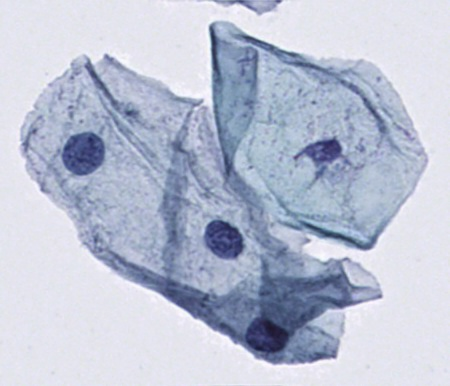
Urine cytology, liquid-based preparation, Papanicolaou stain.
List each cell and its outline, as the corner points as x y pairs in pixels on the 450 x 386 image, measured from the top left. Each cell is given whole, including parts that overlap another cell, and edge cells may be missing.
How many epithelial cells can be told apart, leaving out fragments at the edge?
In this view: 4 superficial squamous cells.
1. Superficial squamous cell: [213 22 209 29 213 63 211 96 217 144 227 185 246 202 259 208 271 225 289 225 307 235 362 251 373 249 379 235 413 192 427 166 426 151 393 85 368 61 331 57 315 59 277 49 269 43 253 39 233 23]
2. Superficial squamous cell: [76 56 67 68 44 85 23 120 19 150 26 175 67 218 78 248 87 258 134 286 156 292 172 290 185 233 189 159 194 132 203 113 204 103 194 96 171 89 140 71 122 65 111 55 101 54 92 61]
3. Superficial squamous cell: [195 109 177 147 161 199 165 243 163 265 156 290 211 328 240 343 249 325 257 319 267 319 284 331 295 331 325 311 344 309 360 301 379 299 381 290 377 281 355 263 345 260 321 261 306 254 308 230 273 212 236 169 233 163 233 147 220 134 213 113 205 106]
4. Superficial squamous cell: [200 309 203 319 209 325 221 331 243 351 272 364 305 366 326 362 341 354 355 293 349 274 335 260 320 255 267 249 255 252 239 263 210 293]